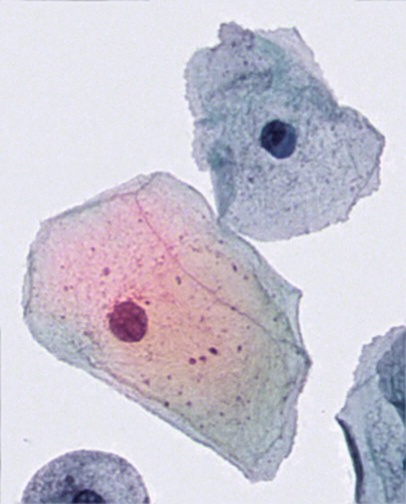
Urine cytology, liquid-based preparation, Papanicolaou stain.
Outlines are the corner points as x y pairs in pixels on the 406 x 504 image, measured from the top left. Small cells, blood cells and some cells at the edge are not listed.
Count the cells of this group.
2 superficial squamous cells.
1. Superficial squamous epithelial cell: [225 24 220 31 221 42 213 47 196 51 185 70 185 95 195 120 193 160 199 169 211 176 219 220 237 233 261 242 287 240 311 234 331 224 343 223 349 218 355 202 375 192 381 184 379 160 385 148 385 136 362 113 337 104 312 51 301 39 297 29 290 26 256 32 245 30 237 24]
2. Superficial squamous epithelial cell: [45 220 29 248 27 273 23 282 23 318 33 337 43 348 65 363 89 372 93 378 105 382 195 442 218 453 237 466 247 480 270 481 283 458 293 448 297 431 297 400 311 370 311 358 306 352 299 328 301 292 279 276 249 242 217 218 198 190 169 172 139 174 103 191 84 204]